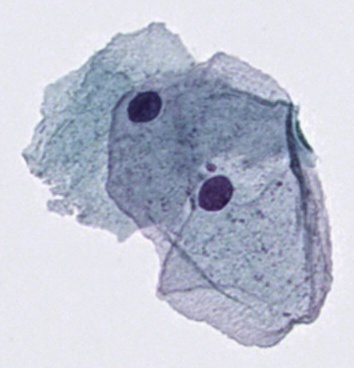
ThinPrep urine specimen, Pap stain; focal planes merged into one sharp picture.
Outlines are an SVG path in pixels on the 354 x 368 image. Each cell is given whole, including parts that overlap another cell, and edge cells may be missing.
1. Superficial squamous epithelial cell: d="M299 104L281 99H261L236 89L202 67L196 61L193 50L186 41L171 33L165 24L152 23L127 35H115L77 70L52 79L40 105V120L20 154L29 172L43 187L50 190L51 197L45 205L54 213L74 217L81 225L111 231L126 241L143 228L171 225L189 195L206 177L199 170V165L211 156L241 157L244 159L245 171L282 163L289 156L298 157L307 166L314 167L317 152L302 129L298 117Z"
2. Superficial squamous epithelial cell: d="M219 49L185 71L166 70L143 78L121 96L113 109L111 166L107 189L117 204L134 220L145 240L153 244L158 252L161 262L158 299L163 304L177 309L183 317L207 324L242 345L264 350L283 343L300 324L313 323L321 316L335 279L333 222L327 189L319 173V158L313 153L302 131L301 106L294 102L291 91L284 84L275 81L262 70L247 66L233 52Z"
Cells identified: 2 superficial squamous cells.